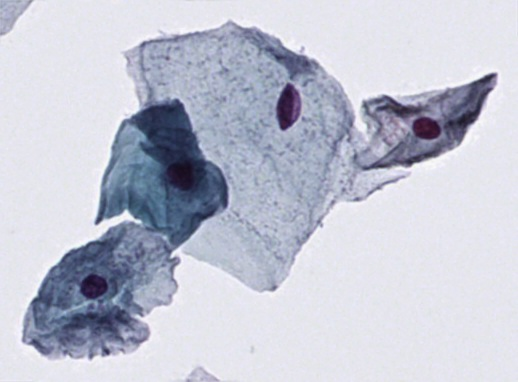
Papanicolaou-stained urine cytology from a healthy person.
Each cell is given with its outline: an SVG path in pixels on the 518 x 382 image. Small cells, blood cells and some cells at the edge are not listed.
- d="M497 76L488 75L469 85L440 91L415 93L405 97L375 95L365 99L359 107V122L365 131V137L342 152L332 166L329 183L334 195L339 201H361L371 190L358 183L355 176L400 171L441 157L456 148L483 109L489 93L497 83Z": superficial squamous cell
- d="M144 41L125 55L127 71L141 105V111H137L127 123L141 137L143 152L152 164L153 172L149 179L125 191V207L128 209L131 202L147 188H157L163 196V220L158 228L168 234L185 253L231 273L252 289L275 291L285 281L302 244L311 237L337 199L335 168L341 145L353 131L355 124L352 103L339 83L317 61L297 55L279 39L254 27H239L230 21L219 29L164 35Z": superficial squamous cell
- d="M162 101L143 107L118 129L113 142L111 161L101 185L97 219L109 221L127 209L134 218L149 228L162 232L175 246L180 247L205 221L217 217L227 209L229 184L221 167L202 150L184 106L178 101Z": superficial squamous cell
- d="M168 238L141 223L123 221L89 244L70 250L46 275L37 291V297L26 313L21 335L24 343L50 359H102L112 355H129L137 350L151 335L143 321L144 317L153 310L170 304L177 291V257Z": superficial squamous cell
4 superficial squamous cells.